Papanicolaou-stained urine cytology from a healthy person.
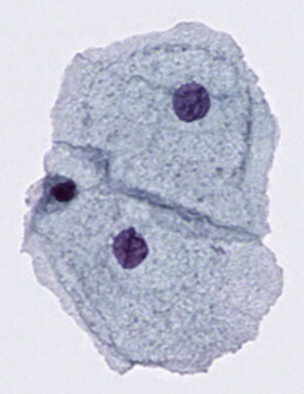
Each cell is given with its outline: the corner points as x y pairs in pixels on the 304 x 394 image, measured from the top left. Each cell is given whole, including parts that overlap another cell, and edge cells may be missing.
Superficial squamous cell at [70 61 50 114 54 145 44 157 46 171 73 175 77 171 89 171 100 179 106 189 142 199 168 213 186 233 196 239 245 243 258 241 266 235 268 175 280 138 280 127 255 73 246 64 242 49 234 39 196 21 184 21 163 33 147 33 99 49 88 49]
Urothelial cell at [80 182 62 174 47 176 25 188 24 205 37 216 55 215 67 210 81 198]
Superficial squamous cell at [27 215 22 249 31 255 37 279 57 296 69 316 88 333 110 368 120 375 126 374 136 365 166 369 182 375 205 372 216 357 234 353 257 337 262 317 270 311 284 289 284 273 274 253 256 236 240 227 214 223 203 215 185 211 142 191 120 187 107 170 103 171 96 184 83 189 72 201 64 205 42 205 32 209]
2 superficial squamous cells and 1 urothelial cell.